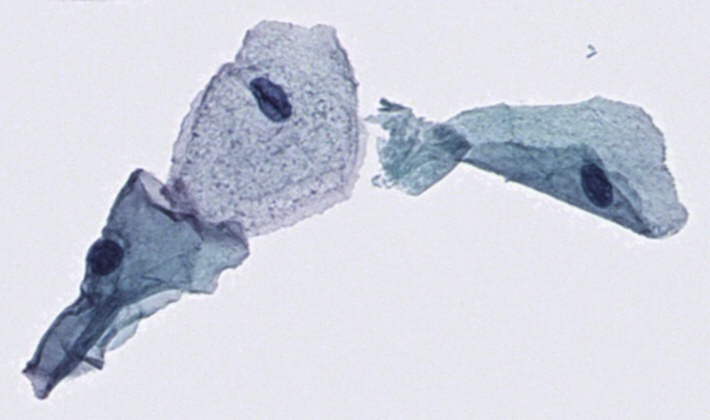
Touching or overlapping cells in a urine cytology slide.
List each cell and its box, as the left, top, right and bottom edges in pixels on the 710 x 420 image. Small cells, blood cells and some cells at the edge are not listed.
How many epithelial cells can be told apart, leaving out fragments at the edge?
In this view: 3 superficial squamous cells.
Superficial squamous cells: left=165, top=20, right=367, bottom=242; left=442, top=96, right=687, bottom=238; left=21, top=170, right=251, bottom=402